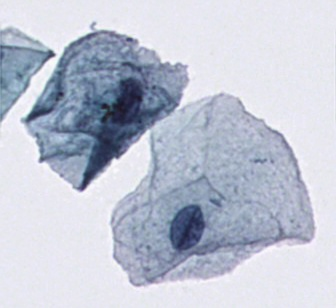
Touching or overlapping cells in a urine cytology slide.
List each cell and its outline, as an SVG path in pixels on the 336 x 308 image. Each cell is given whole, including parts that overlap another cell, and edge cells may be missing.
Superficial squamous epithelial cell at d="M184 65L162 62L131 36L108 30L90 32L64 50L56 71L25 118L23 126L36 140L40 158L45 165L69 181L76 190L82 191L107 169L114 158L123 155L152 126L176 110L188 82V70Z"
Superficial squamous epithelial cell at d="M236 96L216 94L186 104L157 123L151 130L150 170L138 188L117 203L110 219L114 238L113 256L126 270L133 285L153 286L180 280H208L224 276L245 259L272 244L296 246L312 241L316 233L314 213L294 152L280 132L266 126L262 120L246 111Z"
2 superficial squamous cells.